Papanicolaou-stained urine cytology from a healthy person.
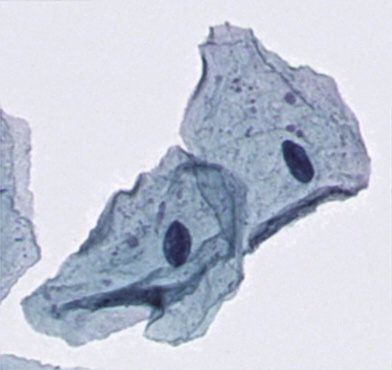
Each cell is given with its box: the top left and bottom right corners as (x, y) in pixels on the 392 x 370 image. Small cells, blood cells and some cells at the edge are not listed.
1. Superficial squamous cell: (180, 23), (372, 255)
2. Superficial squamous cell: (22, 145), (246, 347)
Cells identified: 2 superficial squamous cells.